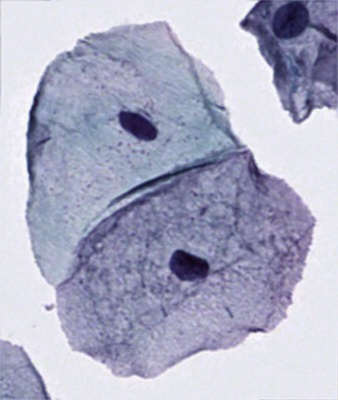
Urine cytology, liquid-based preparation, Papanicolaou stain.
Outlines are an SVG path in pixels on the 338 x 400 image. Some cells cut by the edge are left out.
Superficial squamous cell at d="M167 22L123 24L107 32L88 34L77 42L71 52L60 54L41 76L27 125L29 196L25 222L29 228L35 262L48 283L58 290L115 260L125 250L136 245L145 230L144 211L147 207L178 204L187 185L202 169L221 164L245 149L231 129L222 88L208 67L186 52Z"
Superficial squamous cell at d="M315 216L290 185L262 171L254 161L253 154L244 146L157 178L135 200L117 208L86 236L79 245L73 270L58 284L57 314L69 346L103 362L114 375L121 378H155L183 359L203 350L234 348L251 334L269 333L278 327L287 315L293 300V290L303 276L313 240Z"
Cells identified: 2 superficial squamous cells.